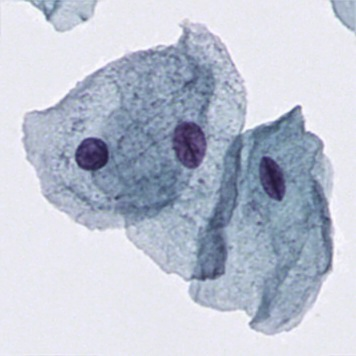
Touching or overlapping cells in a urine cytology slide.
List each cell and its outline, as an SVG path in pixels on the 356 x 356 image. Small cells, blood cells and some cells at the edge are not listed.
Superficial squamous epithelial cell at d="M194 47L184 42L166 40L118 57L93 72L54 104L24 114L22 144L38 185L54 212L78 228L100 231L127 227L184 201L181 199L201 161L205 123L218 90L217 77L211 65Z"
Superficial squamous epithelial cell at d="M188 16L148 75L100 136L95 152L94 169L99 188L122 212L127 222L128 240L137 252L175 280L214 281L228 277L226 229L238 201L240 152L248 117L249 86L245 75L226 54L217 36L203 22Z"
Superficial squamous epithelial cell at d="M300 107L292 109L276 121L248 129L228 146L224 156L222 185L212 215L194 246L192 271L188 276V292L194 301L214 310H240L247 314L248 326L260 334H283L294 330L313 304L332 270L334 224L330 214V198L334 172L332 164L324 154L322 140L304 128V112Z"
Cells identified: 3 superficial squamous cells.